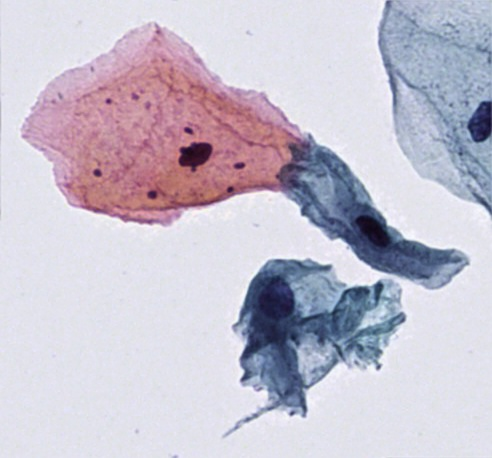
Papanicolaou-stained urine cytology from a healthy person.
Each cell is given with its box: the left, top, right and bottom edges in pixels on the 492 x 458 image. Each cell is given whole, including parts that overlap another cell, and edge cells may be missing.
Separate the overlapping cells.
3 superficial squamous cells.
Superficial squamous cells: left=20, top=23, right=314, bottom=225; left=280, top=141, right=469, bottom=289; left=222, top=259, right=405, bottom=438